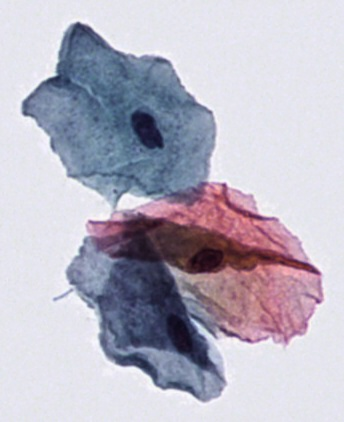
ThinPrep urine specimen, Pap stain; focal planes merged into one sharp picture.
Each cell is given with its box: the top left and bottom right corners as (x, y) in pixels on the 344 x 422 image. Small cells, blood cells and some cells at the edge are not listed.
- (20, 23), (216, 205): superficial squamous epithelial cell
- (105, 181), (324, 345): superficial squamous epithelial cell
- (65, 210), (231, 403): superficial squamous epithelial cell
- (75, 237), (226, 403): superficial squamous epithelial cell
4 superficial squamous cells.